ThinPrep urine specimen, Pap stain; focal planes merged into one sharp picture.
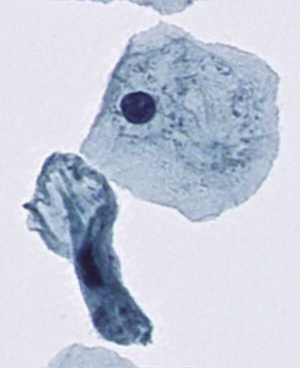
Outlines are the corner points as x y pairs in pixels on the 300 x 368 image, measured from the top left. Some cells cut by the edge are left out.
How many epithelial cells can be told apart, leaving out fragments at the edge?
2 superficial squamous cells.
Superficial squamous cell at [160 23 136 34 129 41 121 60 110 75 100 112 83 141 80 152 87 163 112 184 142 200 173 207 194 222 208 222 251 197 272 167 280 146 276 103 279 79 271 67 248 52 226 44 204 44 178 26]
Superficial squamous cell at [54 153 49 156 36 178 34 196 24 205 26 226 39 235 51 251 73 260 92 324 101 337 120 346 146 344 152 336 152 324 123 285 122 268 112 240 114 222 118 216 118 200 113 188 96 168 83 161 79 155]